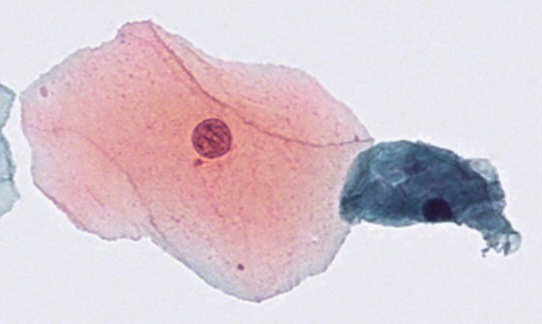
Urine cytology, liquid-based preparation, Papanicolaou stain.
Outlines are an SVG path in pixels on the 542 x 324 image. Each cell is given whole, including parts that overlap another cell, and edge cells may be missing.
1. Superficial squamous epithelial cell: d="M21 92V129L33 150V182L78 229L97 234L105 240L150 238L159 248L191 268L214 288L248 302H263L272 296L288 292L307 276L319 275L327 270L349 233L355 202L371 175L367 152L373 144L372 136L352 111L335 100L310 74L299 68H287L278 64H247L212 58L151 20L123 24L113 39L101 46L82 48Z"
2. Superficial squamous epithelial cell: d="M353 160L339 200V212L346 223L368 222L405 228L413 224L449 222L473 228L497 251L513 254L516 250L517 235L505 214L503 186L489 160H468L447 149L409 140H393L371 145Z"
2 superficial squamous cells.